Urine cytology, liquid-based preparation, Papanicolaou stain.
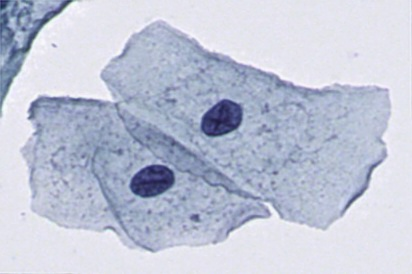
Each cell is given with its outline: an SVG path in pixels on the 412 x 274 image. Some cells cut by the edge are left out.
Superficial squamous cell at d="M104 67L102 80L114 97L118 115L132 139L166 164L210 183L227 187L247 198L271 205L280 218L290 223H301L318 229L330 227L367 189L372 169L386 158L382 136L390 118V96L382 87H298L273 73L237 63L226 55L212 53L164 21H154L141 32L132 35L123 54Z"
Superficial squamous cell at d="M28 111L34 131L22 147V154L30 169L32 209L56 225L66 229L112 231L132 249L163 251L176 245L196 247L222 242L237 227L252 219H263L270 213V207L237 188L191 148L123 103L79 97H39Z"
Cells identified: 2 superficial squamous cells.